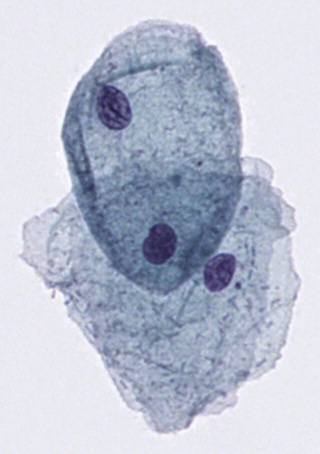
Urine cytology, liquid-based preparation, Papanicolaou stain.
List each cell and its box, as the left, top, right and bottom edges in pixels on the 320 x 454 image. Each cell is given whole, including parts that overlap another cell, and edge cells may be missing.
- left=62, top=19, right=242, bottom=295: superficial squamous epithelial cell
- left=21, top=159, right=300, bottom=433: superficial squamous epithelial cell
Cells identified: 2 superficial squamous cells.